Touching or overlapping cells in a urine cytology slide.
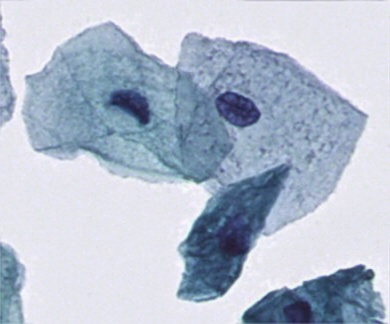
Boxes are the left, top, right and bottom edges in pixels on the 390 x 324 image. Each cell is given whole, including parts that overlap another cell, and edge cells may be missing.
1. Superficial squamous cell: left=23, top=22, right=231, bottom=184
2. Superficial squamous cell: left=175, top=32, right=367, bottom=234
3. Superficial squamous cell: left=177, top=168, right=289, bottom=302
3 superficial squamous cells.